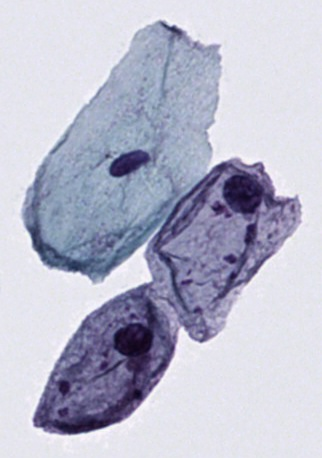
Touching or overlapping cells in a urine cytology slide.
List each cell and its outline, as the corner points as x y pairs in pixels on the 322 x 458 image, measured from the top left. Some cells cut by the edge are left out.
- [217 46 193 41 182 28 163 21 147 25 135 33 126 56 44 159 25 195 21 210 23 225 31 235 33 249 48 268 87 275 91 281 101 283 155 231 169 225 197 196 211 167 213 155 207 139 207 129 215 118 219 102 221 51]: superficial squamous cell
- [261 163 245 163 237 157 217 163 196 188 178 201 167 223 145 250 153 283 162 285 169 291 181 325 189 337 198 343 211 340 225 327 228 313 242 288 301 224 301 202 293 197 278 195 271 177]: superficial squamous cell
- [168 288 160 283 141 285 111 298 87 315 69 339 51 371 33 417 33 424 37 429 60 435 103 429 129 416 146 400 165 375 177 347 179 313]: superficial squamous cell
Cells identified: 3 superficial squamous cells.